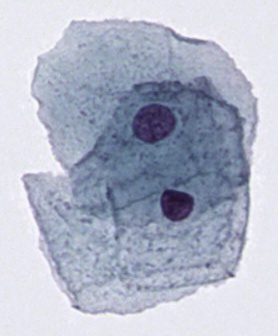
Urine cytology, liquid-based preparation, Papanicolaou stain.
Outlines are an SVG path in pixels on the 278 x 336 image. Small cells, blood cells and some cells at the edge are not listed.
Superficial squamous epithelial cell at d="M37 61L31 84V92L39 107L37 116L49 133L55 158L68 172L79 200L94 211L120 216L147 208L155 202L163 203L173 213L184 208H206L217 204L246 184L251 164V148L257 132V104L246 77L224 49L215 42L180 36L165 25L155 22L75 20L67 26L59 44Z"
Superficial squamous epithelial cell at d="M209 86L141 84L122 97L114 116L88 155L70 167L67 176L47 172L24 176L23 184L39 228V249L50 265L53 280L65 292L74 308L80 312L138 314L161 302L187 298L204 286L221 284L233 278L238 272L247 238L251 144L235 110Z"
Cells identified: 2 superficial squamous cells.